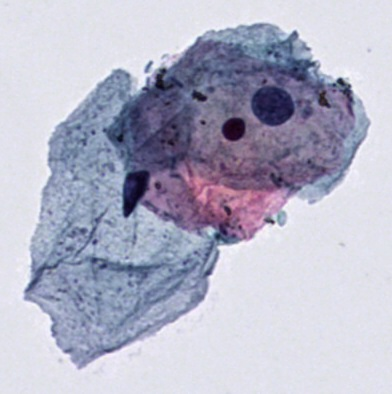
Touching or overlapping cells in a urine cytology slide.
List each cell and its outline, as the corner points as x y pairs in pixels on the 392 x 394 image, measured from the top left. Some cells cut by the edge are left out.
- [109 129 110 141 116 145 130 167 152 173 184 167 199 181 232 193 259 197 280 207 290 197 299 197 302 201 315 203 336 189 350 169 356 149 363 142 370 122 362 101 347 82 323 76 320 66 298 34 288 33 274 23 253 23 204 33 177 58 170 69 151 77 141 95 126 105]: superficial squamous epithelial cell
- [201 44 187 50 170 67 125 100 107 122 104 148 133 200 155 220 197 233 210 241 253 237 279 217 295 197 340 154 351 136 355 123 354 87 337 76 287 68 248 58 231 50 226 43]: superficial squamous epithelial cell
- [122 69 104 79 74 113 53 130 48 142 50 177 43 187 40 217 30 245 32 272 24 298 50 315 55 341 78 367 86 367 100 355 114 352 153 335 164 325 194 309 208 293 210 276 218 263 218 245 222 242 216 233 213 213 203 203 188 168 188 149 192 139 192 116 189 108 179 97 163 96 147 89 138 91 130 73]: superficial squamous epithelial cell
Cells identified: 3 superficial squamous cells.